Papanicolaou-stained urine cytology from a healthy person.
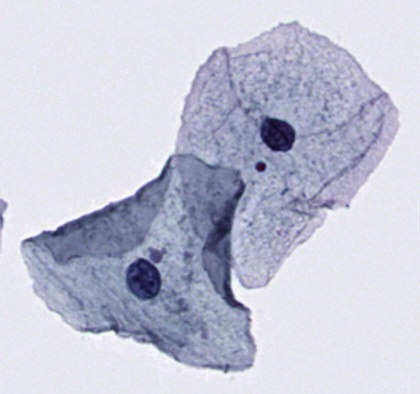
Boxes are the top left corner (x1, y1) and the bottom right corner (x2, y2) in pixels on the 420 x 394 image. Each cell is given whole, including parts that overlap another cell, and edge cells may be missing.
- x1=168, y1=21, x2=400, y2=292: superficial squamous cell
- x1=20, y1=153, x2=256, y2=373: superficial squamous cell
Cells identified: 2 superficial squamous cells.